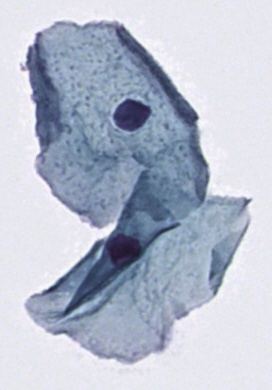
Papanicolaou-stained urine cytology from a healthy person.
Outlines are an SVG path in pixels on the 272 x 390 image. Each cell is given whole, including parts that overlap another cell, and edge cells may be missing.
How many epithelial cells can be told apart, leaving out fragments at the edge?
2 superficial squamous cells.
1. Superficial squamous epithelial cell: d="M56 22L34 37L26 55V66L32 83V100L36 109V137L40 145V153L34 160V167L52 193L90 225L106 227L117 221L127 223L143 238L152 239L160 231L192 213L206 198L210 169L200 147L198 117L162 67L124 25L110 20L84 25L71 21Z"
2. Superficial squamous epithelial cell: d="M246 198L215 195L205 197L160 173L145 172L129 204L122 211L115 230L108 237L94 243L87 255L50 289L28 297L26 312L48 333L70 337L103 359H114L126 365H134L152 353L166 351L172 339L175 322L196 307L208 303L218 293L232 257L250 226Z"